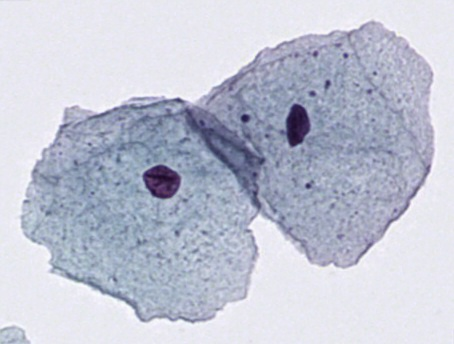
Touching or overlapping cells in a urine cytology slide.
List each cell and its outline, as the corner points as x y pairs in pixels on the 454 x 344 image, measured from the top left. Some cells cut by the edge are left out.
Superficial squamous epithelial cell at [377 22 369 22 351 31 335 30 329 34 307 34 267 48 235 76 202 97 197 105 189 106 187 124 207 150 232 171 253 198 260 215 272 221 285 238 316 266 355 266 362 255 381 238 389 224 405 212 426 180 433 164 435 144 429 117 429 90 433 81 431 66 412 49 405 38 393 34]
Superficial squamous epithelial cell at [69 107 63 112 63 121 55 140 48 145 33 167 31 182 25 190 25 200 21 206 23 234 49 248 52 270 67 280 81 282 93 290 127 302 138 318 145 322 157 318 206 322 228 303 244 299 249 292 253 268 259 256 257 242 251 233 251 222 259 212 261 162 254 151 205 108 173 96 140 96 99 114 77 106]
2 superficial squamous cells.